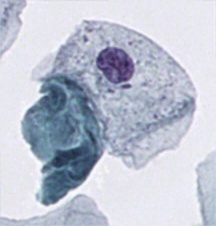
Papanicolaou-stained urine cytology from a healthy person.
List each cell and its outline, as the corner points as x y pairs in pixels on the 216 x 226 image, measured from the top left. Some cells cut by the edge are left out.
- [82 21 56 55 39 69 40 81 44 85 56 85 63 90 84 115 90 133 107 152 130 168 140 169 157 154 180 143 189 129 196 109 196 88 182 66 148 37 116 23]: superficial squamous epithelial cell
- [65 75 51 75 42 81 40 99 22 118 22 137 42 165 42 183 36 196 42 205 58 203 62 197 84 183 104 152 104 123 100 111 85 87]: superficial squamous epithelial cell
Cells identified: 2 superficial squamous cells.